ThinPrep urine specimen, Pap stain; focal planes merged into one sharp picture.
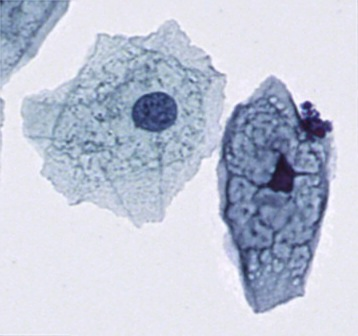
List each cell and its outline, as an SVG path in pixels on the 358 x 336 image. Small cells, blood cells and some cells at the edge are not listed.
1. Superficial squamous epithelial cell: d="M174 20H168L156 31L145 36L99 35L73 80L53 90L31 94L22 102L23 133L43 157L41 172L72 204L92 202L125 217L137 226L161 222L172 197L195 176L202 160L219 146L221 116L225 106V74L213 67L206 52L191 44Z"
2. Superficial squamous epithelial cell: d="M275 76L263 80L245 102L233 109L225 122L215 168L219 214L227 226L225 250L239 270L249 306L258 314L304 294L329 204L331 180L337 169L333 124L317 116L303 117L284 83Z"
In this view: 2 superficial squamous cells.